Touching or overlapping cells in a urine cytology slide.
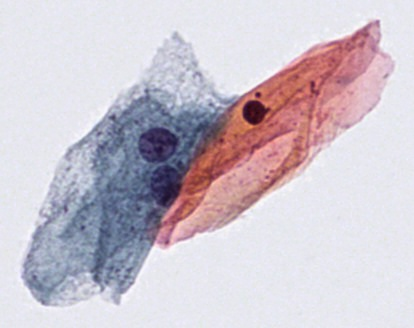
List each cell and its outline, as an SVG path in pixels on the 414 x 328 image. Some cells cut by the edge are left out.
Superficial squamous epithelial cell at d="M379 20L371 21L349 36L319 42L283 66L277 74L241 94L223 110L207 115L198 123L182 170L172 172L158 168L149 177V188L163 212L155 231V242L159 249L168 250L183 240L219 230L237 219L265 195L301 176L323 148L340 133L366 117L379 104L384 86L395 66L389 54L381 49Z"
Superficial squamous epithelial cell at d="M181 35L172 34L166 39L147 68L143 80L121 94L86 137L75 142L58 162L21 268L23 282L41 304L72 306L99 294L113 304L119 303L139 274L168 212L188 183L193 180L204 186L208 182L209 165L221 149L229 126L230 110L211 80L200 70L193 48Z"
In this view: 2 superficial squamous cells.